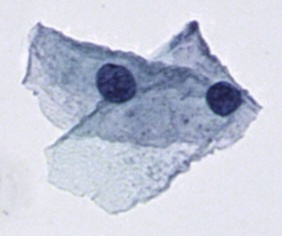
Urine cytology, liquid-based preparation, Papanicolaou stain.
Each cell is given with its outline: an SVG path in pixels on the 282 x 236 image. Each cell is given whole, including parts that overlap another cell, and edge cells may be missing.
1. Superficial squamous cell: d="M38 27L29 50L24 85L55 125L67 134L86 141L114 145L137 142L170 148L179 144L180 136L176 124L177 90L172 67L138 58L101 43L75 40L44 25Z"
2. Superficial squamous cell: d="M261 106L222 68L195 28L173 38L164 53L151 60L129 52H112L103 71L105 96L102 102L69 126L62 137L46 149L45 157L49 166L47 177L53 185L62 190L91 198L109 214H122L137 204L151 201L163 194L175 178L188 171L205 155L224 150L237 142L253 118L261 112Z"
2 superficial squamous cells.